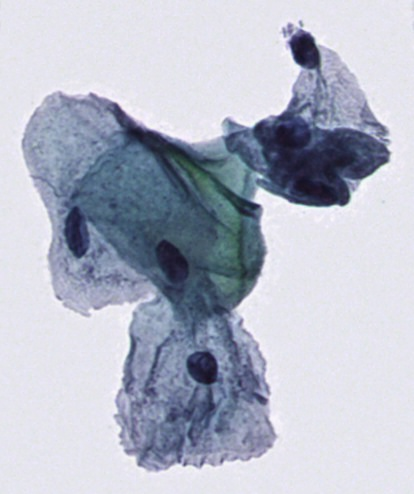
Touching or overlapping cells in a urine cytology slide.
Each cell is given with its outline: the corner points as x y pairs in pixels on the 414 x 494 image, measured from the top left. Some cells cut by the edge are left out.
1. Superficial squamous cell: [49 95 29 119 23 137 23 155 28 171 46 205 54 211 68 207 82 216 125 265 157 287 170 301 181 320 199 323 212 315 236 308 255 286 267 255 267 244 261 231 263 207 255 201 257 175 263 165 263 155 249 131 226 119 223 134 219 138 189 143 148 129 128 116 120 106 96 94]
2. Superficial squamous cell: [159 140 119 138 107 150 87 161 71 179 59 181 36 177 29 181 35 199 49 221 49 271 56 296 67 310 81 321 99 311 154 305 165 301 169 296 202 302 218 294 210 275 210 253 213 245 222 236 220 218 204 195 192 169]
3. Superficial squamous cell: [200 289 185 291 173 297 159 295 142 302 134 312 129 325 131 349 123 365 121 389 115 398 115 420 119 425 119 442 140 467 149 471 162 471 178 463 189 467 216 467 228 461 254 459 270 450 275 442 275 430 269 417 271 389 267 383 267 366 260 347 237 311 221 307]
In this view: 3 superficial squamous cells.